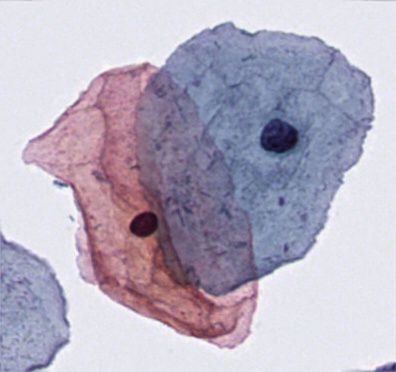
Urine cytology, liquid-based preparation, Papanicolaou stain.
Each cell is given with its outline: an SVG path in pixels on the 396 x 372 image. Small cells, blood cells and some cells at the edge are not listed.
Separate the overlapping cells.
Cells identified: 2 superficial squamous cells.
- d="M315 36H298L270 30L244 32L230 22H224L202 30L180 44L168 56L164 67L156 70L145 84L134 108L136 182L140 191L144 224L156 240L162 266L174 278L191 282L207 292H228L244 282L258 279L303 258L324 228L328 210L342 184L344 172L354 166L362 155L364 136L374 118V93L369 75L349 63L342 53Z": superficial squamous epithelial cell
- d="M102 72L51 127L28 142L22 158L26 163L45 170L59 184L71 188L76 208L82 216L76 236V247L79 251L78 267L81 276L87 282L98 286L118 304L144 317L158 320L182 336L200 338L231 350L250 335L252 316L258 304V279L262 273L254 252L250 219L238 202L230 164L206 130V124L196 104L168 72L148 62Z": superficial squamous epithelial cell